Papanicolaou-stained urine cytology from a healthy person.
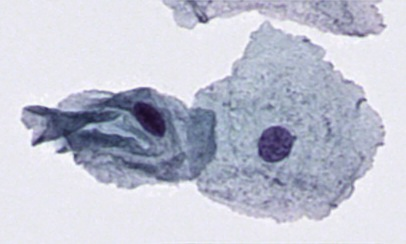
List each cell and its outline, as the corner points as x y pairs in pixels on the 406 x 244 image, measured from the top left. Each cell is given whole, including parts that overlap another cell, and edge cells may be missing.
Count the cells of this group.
Cells identified: 2 superficial squamous cells.
1. Superficial squamous cell: [261 24 251 35 243 56 235 62 231 74 201 88 196 94 185 137 187 162 203 196 239 214 252 218 271 218 278 222 294 222 299 218 323 220 348 199 353 192 355 181 373 166 375 152 385 138 384 126 370 106 364 89 341 76 317 44 301 36 287 34 273 25]
2. Superficial squamous cell: [217 148 215 118 210 110 199 106 187 106 182 100 157 92 154 88 135 88 120 94 111 94 104 90 82 90 63 98 54 108 29 106 21 111 21 122 31 132 34 144 50 144 59 152 69 153 77 166 95 179 120 188 138 188 143 184 179 184 195 180 211 162]